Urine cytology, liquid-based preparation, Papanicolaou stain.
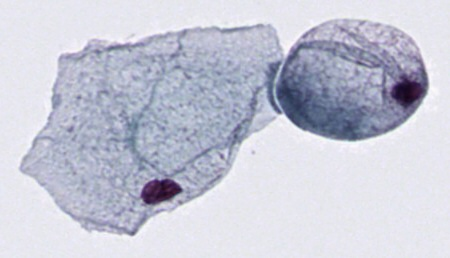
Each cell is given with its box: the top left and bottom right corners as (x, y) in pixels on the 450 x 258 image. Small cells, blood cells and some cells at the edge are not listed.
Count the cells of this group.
Cells identified: 2 superficial squamous cells.
Superficial squamous cells: (275, 19), (429, 141); (19, 23), (284, 237)